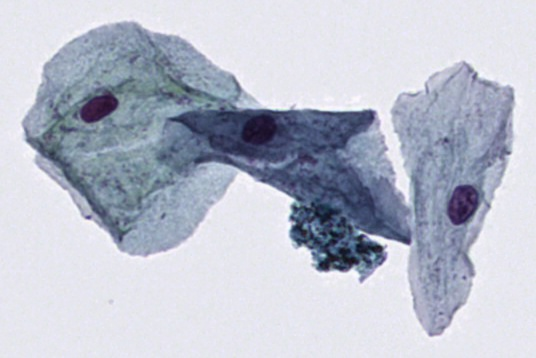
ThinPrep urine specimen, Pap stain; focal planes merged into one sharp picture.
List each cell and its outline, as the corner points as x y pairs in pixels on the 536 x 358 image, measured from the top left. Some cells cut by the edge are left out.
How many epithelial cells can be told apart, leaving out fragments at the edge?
In this view: 3 superficial squamous cells.
- [100 25 63 46 46 63 36 101 22 121 22 133 26 143 36 151 34 161 37 167 67 190 83 216 107 230 119 250 130 255 153 255 170 250 189 238 209 208 230 187 236 175 230 148 238 128 238 116 242 110 252 106 252 100 240 89 230 73 212 65 180 36 154 33 133 21]: superficial squamous epithelial cell
- [152 149 154 157 176 175 188 174 207 163 225 163 280 189 301 203 344 212 356 227 363 231 401 243 413 243 414 215 396 187 396 175 382 135 380 117 374 110 263 111 254 106 249 96 244 96 244 102 240 107 194 109 180 113 164 125]: superficial squamous epithelial cell
- [468 63 456 63 431 76 422 90 398 95 390 115 400 141 402 161 410 182 412 244 408 255 408 281 416 317 422 327 432 335 440 335 450 325 454 314 472 291 476 269 470 251 482 233 492 205 492 197 502 182 514 149 512 115 516 96 513 89 478 77]: superficial squamous epithelial cell